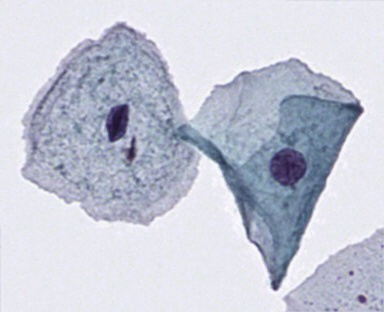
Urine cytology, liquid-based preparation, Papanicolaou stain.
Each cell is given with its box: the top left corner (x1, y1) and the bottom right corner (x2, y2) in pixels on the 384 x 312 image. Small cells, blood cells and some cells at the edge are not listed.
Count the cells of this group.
2 superficial squamous cells.
Superficial squamous cells: x1=22, y1=22, x2=200, y2=224; x1=180, y1=58, x2=364, y2=290